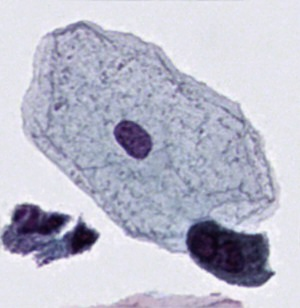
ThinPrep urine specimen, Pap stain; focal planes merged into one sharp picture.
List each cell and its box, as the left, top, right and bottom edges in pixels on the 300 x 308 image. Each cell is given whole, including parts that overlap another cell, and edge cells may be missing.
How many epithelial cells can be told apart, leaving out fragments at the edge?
In this view: 3 superficial squamous cells.
1. Superficial squamous epithelial cell: left=22, top=20, right=280, bottom=254
2. Superficial squamous epithelial cell: left=36, top=222, right=98, bottom=266
3. Superficial squamous epithelial cell: left=186, top=220, right=274, bottom=288